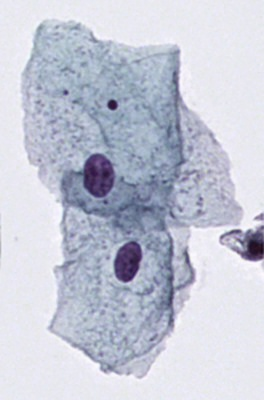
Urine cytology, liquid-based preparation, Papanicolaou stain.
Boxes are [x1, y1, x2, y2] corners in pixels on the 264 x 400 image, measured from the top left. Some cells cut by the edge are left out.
- [22, 20, 244, 234]: superficial squamous cell
- [48, 168, 195, 375]: superficial squamous cell
In this view: 2 superficial squamous cells.